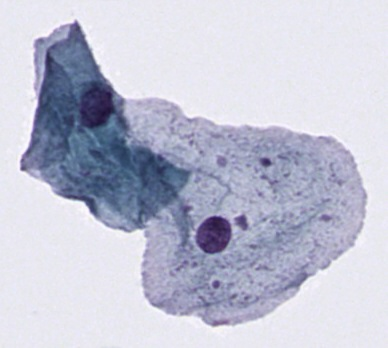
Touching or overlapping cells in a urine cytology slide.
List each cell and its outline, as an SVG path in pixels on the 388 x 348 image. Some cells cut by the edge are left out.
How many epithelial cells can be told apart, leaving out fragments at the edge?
2 superficial squamous cells.
Superficial squamous epithelial cell at d="M68 22L34 42V88L38 106L32 138L20 160V167L26 174L44 181L62 198L85 202L102 224L124 232H136L160 210L176 202L188 179V172L172 159L133 138L128 102L116 93L99 70L79 23Z"
Superficial squamous epithelial cell at d="M124 104V136L116 142L114 151L138 182L136 201L146 238L140 266L142 288L148 302L162 312L173 316H199L208 326H231L251 322L266 316L276 306L290 300L300 290L304 280L330 266L356 242L364 224L366 190L362 186L352 154L336 139L328 136H310L286 130L281 126H224L203 118H187L178 107L158 98L129 100Z"